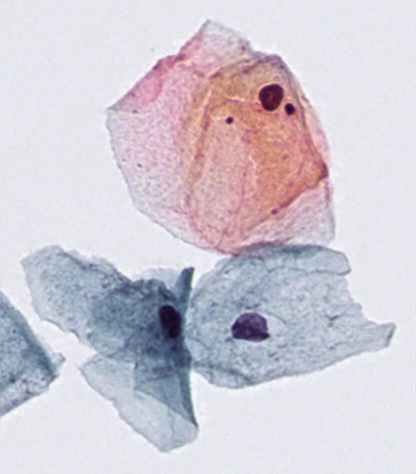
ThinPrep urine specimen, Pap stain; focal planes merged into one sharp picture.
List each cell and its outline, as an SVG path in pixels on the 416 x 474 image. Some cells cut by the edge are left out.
- d="M204 21L177 53L153 64L152 69L106 113L112 153L134 204L140 212L173 236L204 251L228 257L255 255L267 249H323L331 243L336 223L334 189L330 179V143L319 116L281 56L276 53H260L253 49L244 35L218 21Z": superficial squamous epithelial cell
- d="M22 259L26 282L32 295V306L37 315L75 334L100 354L120 359H137L160 346L180 342L182 309L190 296L192 285L190 270L149 269L138 278L129 279L102 257H85L80 253L66 251L58 245L46 246Z": superficial squamous epithelial cell
- d="M170 336L171 344L181 349L194 372L217 387L243 389L272 379L304 375L324 369L346 357L384 349L394 335L395 327L390 323H373L365 318L361 307L349 295L346 275L350 267L342 253L310 245L260 243L242 250L234 257L221 260L197 282L196 289L186 304L181 325Z": superficial squamous epithelial cell
- d="M131 278L107 285L93 299L90 312L96 347L83 360L79 370L86 383L97 390L149 446L165 454L188 446L195 440L188 392L191 325L182 301L167 284L156 280Z": superficial squamous epithelial cell
In this view: 4 superficial squamous cells.